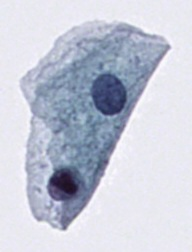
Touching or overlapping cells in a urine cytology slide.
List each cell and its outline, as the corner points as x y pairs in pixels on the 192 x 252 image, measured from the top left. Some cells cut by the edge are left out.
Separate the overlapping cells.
Cells identified: 2 superficial squamous cells.
Superficial squamous epithelial cell at [122 22 92 20 68 30 61 35 39 65 26 73 20 82 33 120 52 132 54 141 51 158 54 170 91 193 101 180 128 118 158 62 170 50 166 38 142 32]
Superficial squamous epithelial cell at [166 37 137 25 118 25 60 54 36 74 31 94 32 133 27 148 28 202 36 219 50 222 61 230 71 230 68 227 98 187 157 68 172 48]